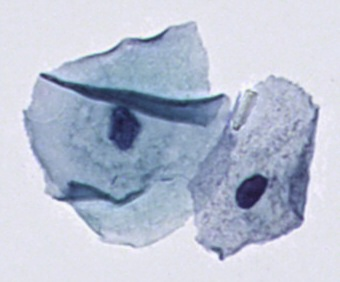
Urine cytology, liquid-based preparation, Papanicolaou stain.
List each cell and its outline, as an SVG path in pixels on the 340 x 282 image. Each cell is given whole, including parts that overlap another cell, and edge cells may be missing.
1. Superficial squamous cell: d="M191 21L173 25L156 37L122 39L106 53H95L68 61L51 73L38 75L32 100L24 111V127L30 147L44 171L47 193L52 199L72 204L96 235L108 243L147 247L176 231L192 213L210 201L228 173L234 149L232 99L227 95L211 94L208 57L202 45L200 31Z"
2. Superficial squamous cell: d="M288 79L267 77L256 87L241 94L232 109L226 129L188 180V196L192 205L196 239L204 249L218 258L226 259L247 245L274 241L296 230L304 222L310 165L316 144L318 105L303 88Z"
In this view: 2 superficial squamous cells.